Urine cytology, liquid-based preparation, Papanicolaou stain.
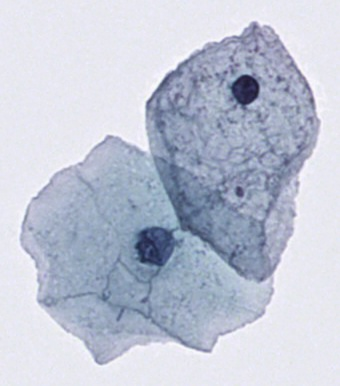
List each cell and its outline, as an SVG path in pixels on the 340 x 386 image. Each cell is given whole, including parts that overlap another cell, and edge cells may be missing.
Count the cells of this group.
In this view: 2 superficial squamous cells.
Superficial squamous cell at d="M251 23L236 37L206 43L162 79L146 103V134L154 166L180 221L200 235L240 275L250 279H268L280 261L292 233L300 169L316 147L320 120L308 81L273 28L262 23Z"
Superficial squamous cell at d="M110 135L98 143L86 159L53 176L28 204L20 233V245L36 263L37 298L40 306L65 330L80 338L95 362L103 365L135 345L174 341L196 351L210 353L221 335L244 327L263 315L274 293L270 275L276 267L275 255L268 249L258 223L230 207L212 185L177 165L151 157L140 147Z"